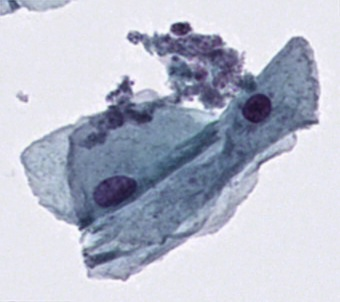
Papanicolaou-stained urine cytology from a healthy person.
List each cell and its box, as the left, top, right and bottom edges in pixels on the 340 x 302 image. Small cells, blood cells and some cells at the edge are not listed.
Superficial squamous cell at left=178, top=37, right=322, bottom=183
Superficial squamous cell at left=20, top=80, right=214, bottom=227
Superficial squamous cell at left=70, top=119, right=259, bottom=281
3 superficial squamous cells.